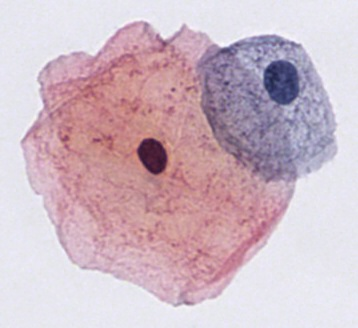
Papanicolaou-stained urine cytology from a healthy person.
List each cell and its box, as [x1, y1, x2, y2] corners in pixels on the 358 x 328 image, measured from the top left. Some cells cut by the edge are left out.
- [199, 34, 337, 181]: superficial squamous cell
- [21, 20, 301, 306]: superficial squamous cell
Cells identified: 2 superficial squamous cells.